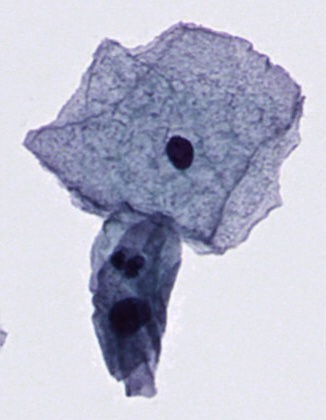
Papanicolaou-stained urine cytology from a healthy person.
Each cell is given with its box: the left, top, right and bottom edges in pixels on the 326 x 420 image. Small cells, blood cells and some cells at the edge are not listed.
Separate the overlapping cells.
Cells identified: 2 superficial squamous cells.
Superficial squamous cells: left=23, top=22, right=303, bottom=256; left=89, top=210, right=183, bottom=398